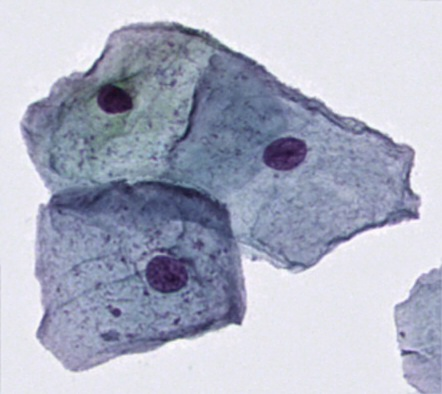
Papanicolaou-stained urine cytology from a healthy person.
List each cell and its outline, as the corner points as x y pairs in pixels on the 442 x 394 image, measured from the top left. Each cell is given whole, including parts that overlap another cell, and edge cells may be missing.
1. Superficial squamous cell: [22 117 21 135 29 157 59 207 85 215 128 215 144 221 190 219 215 227 229 236 231 222 220 195 247 182 263 169 285 126 285 109 267 74 256 63 223 47 206 32 174 21 133 23 113 31 100 57 90 70 67 75 57 81 49 97 32 104]
2. Superficial squamous cell: [131 185 140 192 140 204 145 209 162 215 192 219 213 227 237 243 246 259 265 261 273 267 293 273 300 273 314 266 337 245 363 231 414 221 419 217 421 198 409 186 409 176 415 160 415 151 412 148 395 142 355 117 333 113 315 97 308 97 296 88 280 82 251 58 224 47 214 54 195 83 186 126 169 143 160 178 137 181]
3. Superficial squamous cell: [215 197 197 189 166 181 113 181 106 185 78 185 55 193 39 207 37 214 35 275 41 286 43 317 37 329 39 343 68 370 88 371 117 355 154 351 175 339 193 339 241 323 247 311 247 289 243 279 241 255 233 239 227 212]
4. Superficial squamous cell: [437 269 431 269 419 276 410 297 400 302 393 311 403 377 414 390 421 393 439 393 441 390 441 273]
4 superficial squamous cells.